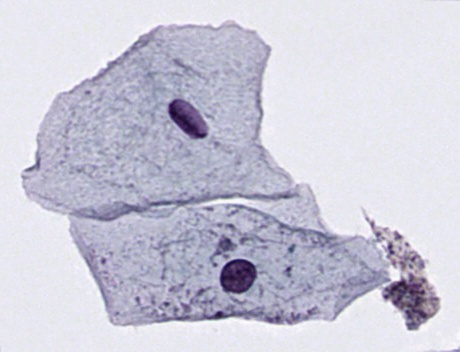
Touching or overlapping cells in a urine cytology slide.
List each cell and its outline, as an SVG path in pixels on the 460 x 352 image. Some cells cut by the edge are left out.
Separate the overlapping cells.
2 superficial squamous cells.
- d="M269 46L257 33L236 22H225L216 28L203 24H168L146 32L132 48L103 67L96 76L56 96L38 128L36 162L22 173V184L28 198L52 212L108 220L127 210H154L220 198H242L254 204H262L285 196L294 188V182L260 143L263 117L262 76L270 57Z": superficial squamous epithelial cell
- d="M390 270L385 257L373 241L360 236H339L331 233L324 226L312 188L307 184H296L284 196L257 206L228 202L131 206L113 202L84 206L74 210L70 216V232L102 294L108 320L116 326L196 322L233 316L270 324H298L308 320L331 322L350 302L384 284L390 277Z": superficial squamous epithelial cell